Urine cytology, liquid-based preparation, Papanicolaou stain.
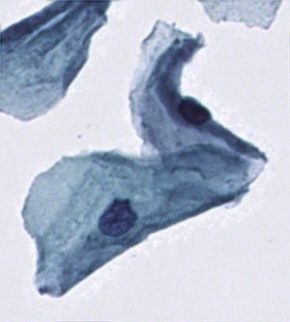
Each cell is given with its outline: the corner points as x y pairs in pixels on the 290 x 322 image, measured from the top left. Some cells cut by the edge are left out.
Superficial squamous cell at [160 21 139 48 139 65 129 89 131 123 145 143 146 157 156 164 167 186 175 189 200 187 219 202 232 205 237 201 235 189 253 180 267 159 260 150 216 122 203 103 182 93 183 67 203 47 204 38 177 31 167 21]
Superficial squamous cell at [263 167 256 167 245 159 203 147 171 155 157 155 148 151 139 157 116 149 89 151 62 158 51 169 35 177 21 213 25 231 37 243 36 289 41 295 61 297 72 286 153 232 201 215 219 205 238 204]
In this view: 2 superficial squamous cells.